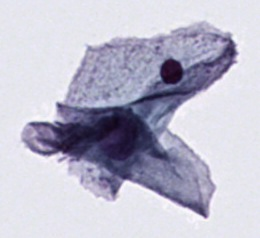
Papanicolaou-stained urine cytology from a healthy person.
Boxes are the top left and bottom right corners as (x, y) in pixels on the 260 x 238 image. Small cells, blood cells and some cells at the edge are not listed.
- (56, 23), (238, 202): superficial squamous cell
- (22, 104), (217, 220): superficial squamous cell
2 superficial squamous cells.